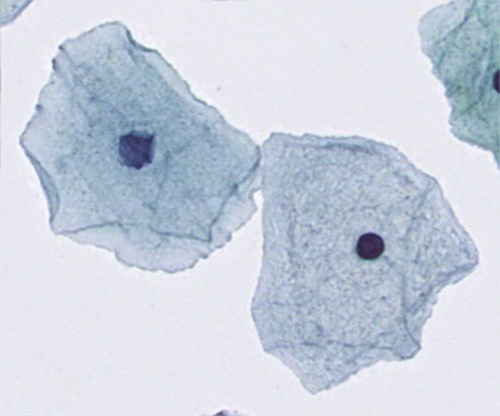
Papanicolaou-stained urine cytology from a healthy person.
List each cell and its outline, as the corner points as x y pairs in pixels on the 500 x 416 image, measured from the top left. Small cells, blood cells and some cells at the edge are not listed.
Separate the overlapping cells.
Cells identified: 2 superficial squamous cells.
- [101 24 62 44 52 60 52 76 38 96 36 110 24 129 20 144 42 182 50 208 50 226 54 234 80 244 106 248 120 264 131 268 181 272 226 244 254 214 254 196 260 184 260 152 253 140 229 125 217 109 195 99 186 83 160 52 138 44 129 29 120 22]: superficial squamous epithelial cell
- [276 132 269 135 261 149 260 184 264 197 262 264 250 311 262 348 283 361 308 392 319 394 375 363 403 362 415 357 420 350 423 326 432 313 440 290 470 274 478 264 478 252 468 232 456 220 438 182 420 171 394 147 360 136 293 136]: superficial squamous epithelial cell